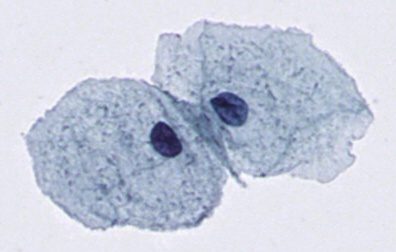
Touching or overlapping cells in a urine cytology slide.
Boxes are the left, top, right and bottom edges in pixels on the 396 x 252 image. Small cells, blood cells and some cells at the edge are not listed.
Superficial squamous cells: left=152, top=20, right=374, bottom=184; left=26, top=78, right=228, bottom=232
Cells identified: 2 superficial squamous cells.